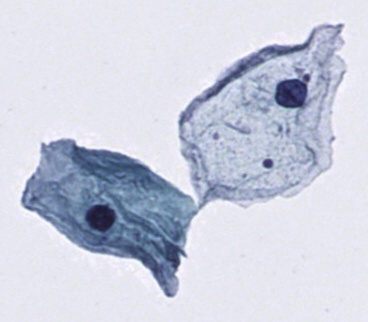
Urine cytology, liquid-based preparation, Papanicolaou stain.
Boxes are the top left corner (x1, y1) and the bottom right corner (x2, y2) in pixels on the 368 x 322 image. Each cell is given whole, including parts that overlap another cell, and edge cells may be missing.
Superficial squamous cells: x1=178, y1=23, x2=346, y2=207; x1=22, y1=139, x2=196, y2=297
In this view: 2 superficial squamous cells.